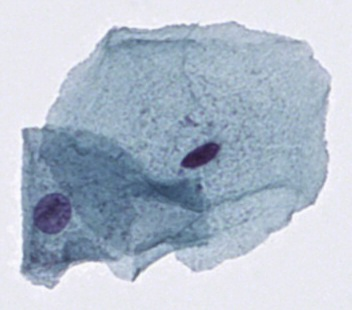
Papanicolaou-stained urine cytology from a healthy person.
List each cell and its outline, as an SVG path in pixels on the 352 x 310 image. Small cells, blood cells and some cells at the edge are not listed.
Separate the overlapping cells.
2 superficial squamous cells.
1. Superficial squamous epithelial cell: d="M309 44L276 33L252 31L234 21L214 25H170L160 29L116 27L104 35V39L86 61L68 73L58 93V99L48 113L46 127L42 128L40 147L56 185L70 198L91 234L102 245L110 267L124 278L134 279L162 256L175 252L188 269L207 271L222 261L252 251L268 236L286 226L295 212L315 202L328 172L325 132L330 76L315 59Z"
2. Superficial squamous epithelial cell: d="M24 129L22 273L28 281L52 289L70 266L90 261L108 263L115 272L119 264L131 257L156 233H162L168 238L170 248L167 252L198 243L206 231V203L203 194L193 183L158 181L148 177L132 153L96 133L58 127Z"